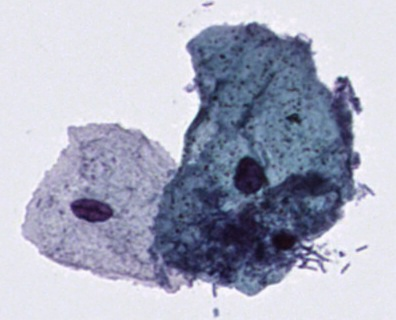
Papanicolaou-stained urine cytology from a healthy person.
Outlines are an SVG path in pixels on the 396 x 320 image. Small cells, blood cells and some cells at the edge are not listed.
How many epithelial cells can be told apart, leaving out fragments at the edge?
Cells identified: 3 superficial squamous cells.
1. Superficial squamous epithelial cell: d="M307 35L278 36L263 25L253 22L239 26L216 24L194 36L186 46L194 64L195 79L192 87L201 96L202 104L184 135L182 165L161 196L154 221V243L162 260L191 280L229 284L250 251L266 235L286 234L298 240H310L320 236L341 220L346 202L356 194L352 174L360 164V157L352 148V114L320 82L312 60V44Z"
2. Superficial squamous epithelial cell: d="M70 128L68 146L56 164L47 171L30 198L22 224L24 238L46 257L69 268L88 270L96 276L112 280H129L142 286H154L166 292L182 290L193 280L200 260L196 242V221L201 206L192 195L189 178L177 168L164 147L134 128H123L118 124H86Z"
3. Superficial squamous epithelial cell: d="M340 183L320 169L297 172L273 188L229 210L216 212L191 226L184 234L185 249L195 266L207 278L235 295L257 298L278 283L276 288L295 273L304 248L343 211L345 195Z"